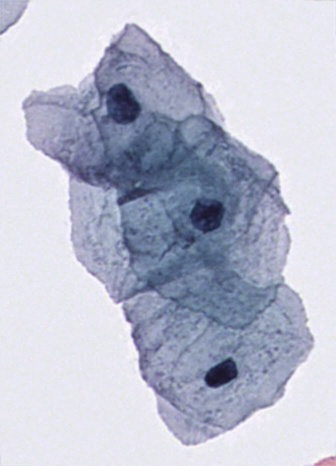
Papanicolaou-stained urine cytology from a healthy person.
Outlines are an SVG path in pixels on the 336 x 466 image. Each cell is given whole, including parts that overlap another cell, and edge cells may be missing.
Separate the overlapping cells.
Cells identified: 3 superficial squamous cells.
1. Superficial squamous epithelial cell: d="M134 23H128L116 35L99 61L96 71L79 86L65 85L50 91H34L26 97L22 107L26 119V136L36 149L62 165L70 176L88 185L114 187L122 199L167 191L205 174L210 164L201 147L212 140L220 129L216 101L201 84L163 52L146 31Z"
2. Superficial squamous epithelial cell: d="M148 119L102 161L88 170L72 175L70 215L74 250L78 256L89 251L95 253L97 267L94 273L106 285V291L114 301H125L140 291H156L170 301L206 315L224 327L244 329L264 312L273 301L277 290L282 287V273L290 251V235L286 227L290 209L280 194L276 170L269 161L208 119L192 117L178 123L158 117Z"
3. Superficial squamous epithelial cell: d="M168 261L151 272L144 287L124 301L122 313L132 325L133 342L140 356V374L156 394L162 421L183 444L200 445L235 428L256 411L277 403L283 397L288 381L314 349V337L308 329V317L302 299L295 290L283 282L273 285L251 283L232 267L214 261Z"